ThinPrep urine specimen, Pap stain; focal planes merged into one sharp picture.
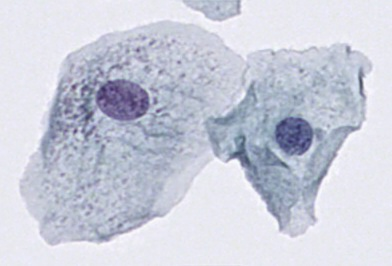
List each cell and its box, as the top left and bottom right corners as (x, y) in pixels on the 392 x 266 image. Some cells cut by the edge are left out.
Superficial squamous cells: (206, 43), (372, 237); (20, 21), (246, 245)
In this view: 2 superficial squamous cells.